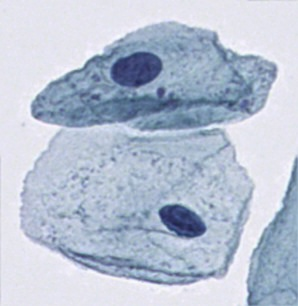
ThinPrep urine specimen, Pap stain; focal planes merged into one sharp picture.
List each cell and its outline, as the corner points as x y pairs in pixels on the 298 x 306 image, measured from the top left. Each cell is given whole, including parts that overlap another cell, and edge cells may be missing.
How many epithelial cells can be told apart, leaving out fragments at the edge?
2 superficial squamous cells.
- [279 71 273 62 263 57 239 55 229 51 221 45 217 33 211 29 191 27 174 21 155 23 135 30 119 41 111 42 81 70 49 83 32 102 31 115 43 123 83 129 123 123 145 133 229 125 243 121 262 109]: superficial squamous epithelial cell
- [27 173 19 211 21 229 27 237 42 247 61 254 70 262 97 273 161 285 188 285 201 279 220 279 228 274 241 243 241 233 251 213 255 189 252 177 237 161 235 147 223 129 192 129 138 135 120 125 65 127 56 133 48 148 39 155 32 170]: superficial squamous epithelial cell